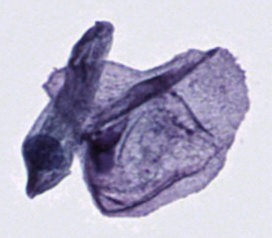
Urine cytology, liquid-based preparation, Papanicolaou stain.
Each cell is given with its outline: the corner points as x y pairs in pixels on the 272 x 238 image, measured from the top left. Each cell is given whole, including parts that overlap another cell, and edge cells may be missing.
1. Superficial squamous cell: [110 20 93 23 74 43 67 58 64 81 42 108 22 143 21 157 27 170 26 197 30 202 61 183 72 167 82 130 92 111 113 49 114 25]
2. Superficial squamous cell: [66 65 51 73 40 89 64 121 85 164 100 174 115 173 118 171 116 155 122 133 139 107 153 97 148 76 142 70 115 62]
3. Superficial squamous cell: [229 49 190 49 159 67 145 71 95 120 85 138 83 172 96 206 106 215 130 219 147 217 165 209 174 201 206 189 219 177 217 175 243 124 251 101 245 73]
In this view: 3 superficial squamous cells.